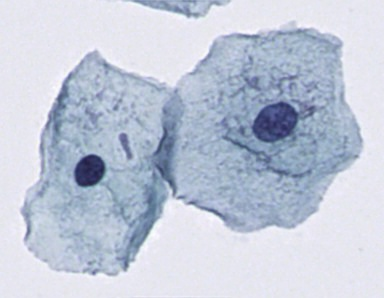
Papanicolaou-stained urine cytology from a healthy person.
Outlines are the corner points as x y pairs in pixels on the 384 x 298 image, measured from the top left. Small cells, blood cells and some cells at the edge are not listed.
Superficial squamous epithelial cell at [338 38 310 27 293 24 254 35 234 33 218 37 203 60 189 74 179 79 171 99 164 107 164 140 154 158 154 165 173 195 190 206 216 213 232 231 253 233 273 225 291 229 311 216 319 207 332 179 350 167 362 151 362 135 344 96 342 43]
Superficial squamous epithelial cell at [94 51 88 53 64 79 64 85 52 103 40 138 42 175 28 189 22 207 26 223 24 243 32 255 56 271 86 275 120 275 127 270 151 227 160 219 164 203 170 195 176 171 176 129 184 107 176 91 162 81 118 69 108 63 102 54]
Cells identified: 2 superficial squamous cells.